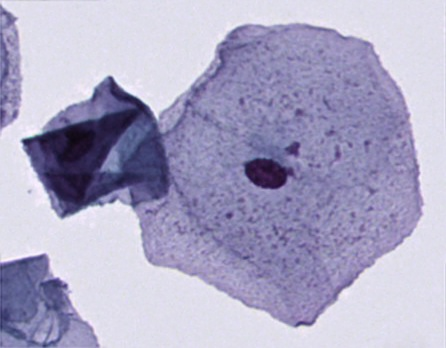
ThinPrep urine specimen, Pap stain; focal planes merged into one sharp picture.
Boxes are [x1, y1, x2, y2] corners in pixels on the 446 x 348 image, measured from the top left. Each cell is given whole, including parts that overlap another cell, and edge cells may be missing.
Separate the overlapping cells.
Cells identified: 2 superficial squamous cells.
Superficial squamous cells: [22, 78, 169, 218]; [121, 24, 423, 328]